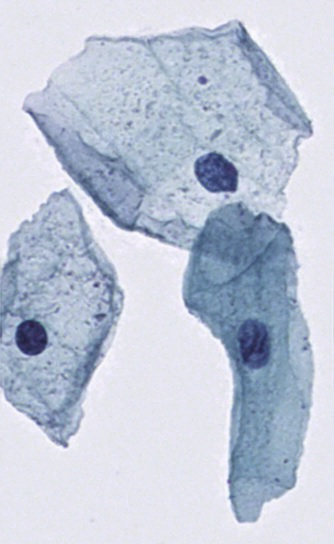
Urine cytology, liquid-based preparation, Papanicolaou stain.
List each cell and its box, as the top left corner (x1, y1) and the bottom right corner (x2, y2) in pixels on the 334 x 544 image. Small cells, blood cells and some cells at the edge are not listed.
- x1=23, y1=20, x2=313, y2=272: superficial squamous cell
- x1=1, y1=190, x2=125, y2=446: superficial squamous cell
- x1=183, y1=202, x2=315, y2=524: superficial squamous cell
3 superficial squamous cells.